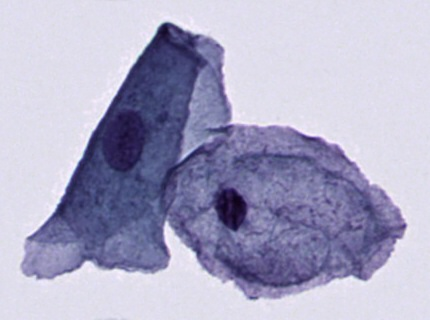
ThinPrep urine specimen, Pap stain; focal planes merged into one sharp picture.
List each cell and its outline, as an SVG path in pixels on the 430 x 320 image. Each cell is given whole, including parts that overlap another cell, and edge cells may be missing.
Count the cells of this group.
In this view: 2 superficial squamous cells.
1. Superficial squamous epithelial cell: d="M213 38L191 34L171 22L160 25L154 39L130 70L115 100L95 128L85 154L69 182V188L56 210L38 231L26 239L25 256L21 264V271L25 276L56 278L77 270L87 260L102 270L117 268L145 274L159 272L167 266L169 248L163 240V224L180 183L188 170L203 166L209 161L233 120L232 107L227 100L223 83L225 54Z"
2. Superficial squamous epithelial cell: d="M163 186V212L171 230L187 248L197 254L202 267L212 276L223 282L237 284L246 297L255 300L287 298L345 276L367 280L386 263L396 241L407 230L399 208L381 188L366 179L337 144H331L318 136L301 134L285 126L231 124L182 159L169 172Z"